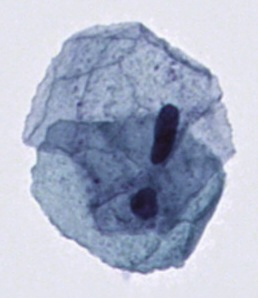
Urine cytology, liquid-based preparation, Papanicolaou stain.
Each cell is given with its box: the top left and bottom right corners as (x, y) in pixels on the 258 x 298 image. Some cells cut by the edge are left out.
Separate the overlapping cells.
Cells identified: 2 superficial squamous cells.
- (24, 20), (236, 234): superficial squamous cell
- (31, 121), (227, 273): superficial squamous cell